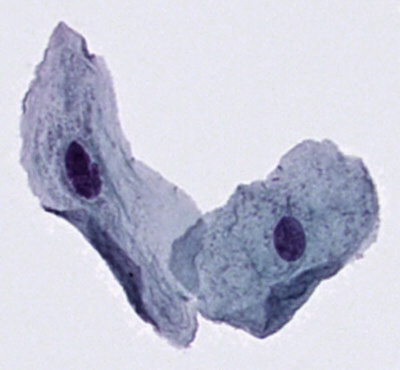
Urine cytology, liquid-based preparation, Papanicolaou stain.
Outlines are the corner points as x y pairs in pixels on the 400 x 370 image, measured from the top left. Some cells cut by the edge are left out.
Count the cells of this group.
Cells identified: 2 superficial squamous cells.
Superficial squamous epithelial cell at [61 23 54 30 44 59 38 64 34 79 22 101 21 165 42 209 77 227 104 257 139 316 162 339 178 349 184 349 191 344 198 328 194 298 202 279 200 259 206 247 204 219 185 191 148 165 134 159 130 143 120 128 114 83 104 60 90 53 80 33]
Superficial squamous epithelial cell at [362 160 343 154 334 142 326 139 304 141 284 155 269 176 237 187 222 207 205 214 180 236 170 251 170 271 195 297 201 315 209 321 224 323 246 331 257 339 265 339 289 322 324 279 336 275 346 264 360 259 375 242 380 229 378 192]